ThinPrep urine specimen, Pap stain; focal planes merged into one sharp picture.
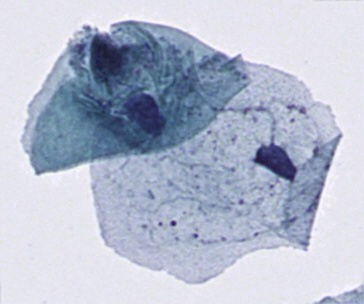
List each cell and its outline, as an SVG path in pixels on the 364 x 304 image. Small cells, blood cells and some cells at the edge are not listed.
1. Superficial squamous cell: d="M246 60L238 56H224L194 36L162 24L117 22L109 27L108 32H99L85 26L73 36L49 74L46 84L29 104L28 123L22 135V146L30 157L33 169L39 174L76 168L100 158H112L121 154H148L170 149L211 123L219 110L239 93L246 82Z"
2. Superficial squamous cell: d="M286 72L264 64H252L243 58H234L217 77L200 79L194 87L190 102L172 106L159 128L148 136L142 135L119 117L108 114L102 125L105 149L90 164L92 198L100 234L107 246L135 264L151 270L168 272L190 284L208 281L241 256L254 250H274L280 246L306 250L310 244L318 202L342 134L332 110L325 104L316 102L303 83Z"
Cells identified: 2 superficial squamous cells.